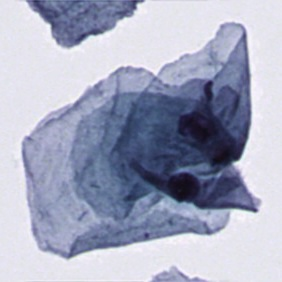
Touching or overlapping cells in a urine cytology slide.
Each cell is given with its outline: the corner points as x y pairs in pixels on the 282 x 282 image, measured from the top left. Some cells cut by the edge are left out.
1. Superficial squamous cell: [241 23 223 24 213 41 204 48 164 66 150 92 127 108 121 131 108 149 105 159 109 177 123 192 138 195 145 191 157 191 167 195 179 195 179 178 183 173 209 177 239 160 251 125 251 77 247 31]
2. Superficial squamous cell: [263 203 249 193 234 166 215 161 208 152 207 143 213 124 205 110 159 83 151 72 141 67 117 69 107 79 87 89 74 103 45 116 25 137 23 143 23 166 27 181 27 201 31 207 33 236 40 250 66 259 72 259 91 249 121 247 180 233 214 235 226 227 234 211 257 211]
2 superficial squamous cells.